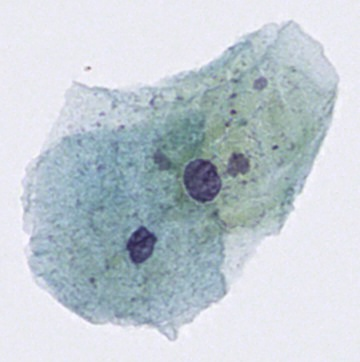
Touching or overlapping cells in a urine cytology slide.
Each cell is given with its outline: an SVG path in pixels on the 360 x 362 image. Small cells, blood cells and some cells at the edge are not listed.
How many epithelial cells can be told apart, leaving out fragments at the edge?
2 superficial squamous cells.
Superficial squamous epithelial cell at d="M299 23L289 22L280 27H261L247 33L228 53L206 67L156 82L87 85L79 79L73 81L61 119L41 143L37 173L38 211L26 239L28 261L47 295L92 321L110 323L127 314L146 316L153 325L176 317L190 303L211 304L228 295L257 248L283 229L298 194L305 186L316 155L330 131L335 103V71L326 63L323 50Z"
Superficial squamous epithelial cell at d="M190 109H179L134 124H109L88 128L44 151L27 167L23 175L22 228L29 236L24 254L38 286L90 325L149 326L160 331L167 342L172 343L179 327L188 324L208 307L229 295L227 281L221 274L229 221L228 209L211 188L204 174V116Z"